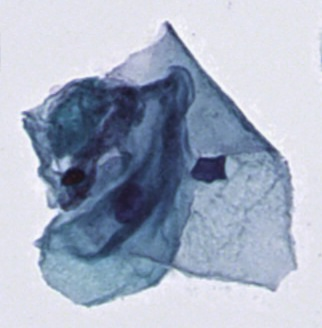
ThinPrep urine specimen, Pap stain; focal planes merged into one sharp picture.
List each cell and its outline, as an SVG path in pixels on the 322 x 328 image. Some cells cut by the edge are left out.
- d="M185 72H177L163 83L143 90L118 88V95L131 101L136 108L150 106L155 110L153 124L145 138L133 148L129 170L122 179L102 191L85 207L61 211L52 219L37 242L41 254L39 268L45 282L79 305L98 306L156 286L169 272L175 259L195 192L187 171L186 116L192 88L189 76Z": superficial squamous cell
- d="M168 22L163 23L161 36L154 45L135 53L107 76V83L117 107L122 108L137 102H152L159 110L149 163L137 176L145 191L147 215L142 219L133 218L128 213L124 201L112 193L106 200L112 219L111 229L85 251L69 252L60 243L62 232L71 220L81 215L79 212H67L56 218L40 239L39 266L44 278L55 289L75 299L72 267L91 265L118 254L144 257L161 265L171 266L183 275L193 278L261 286L267 290H277L282 279L297 266V250L291 232L293 186L291 170L278 149L262 137L237 104L201 70Z": superficial squamous cell
2 superficial squamous cells.